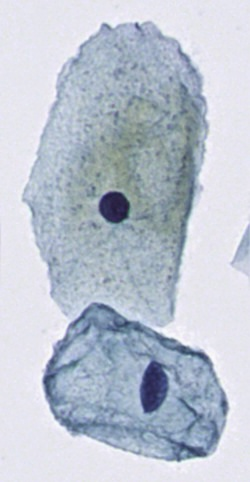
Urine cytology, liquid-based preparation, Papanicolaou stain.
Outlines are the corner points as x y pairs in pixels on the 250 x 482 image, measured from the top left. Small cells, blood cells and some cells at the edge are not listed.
1. Superficial squamous cell: [152 21 125 23 116 27 105 25 81 45 76 56 65 63 57 79 57 97 39 143 37 161 23 192 23 199 33 213 31 224 39 253 49 267 51 297 74 323 100 331 123 331 133 325 162 329 170 324 175 316 179 269 187 238 189 213 201 191 199 172 205 159 205 138 209 129 205 117 207 103 203 97 203 77 180 45 161 33]
2. Superficial squamous cell: [74 318 57 342 43 375 43 390 55 418 70 434 92 437 105 445 163 461 201 459 215 453 225 429 229 401 217 379 213 362 205 351 158 333 139 321 125 319 106 303 92 303 79 317]
In this view: 2 superficial squamous cells.